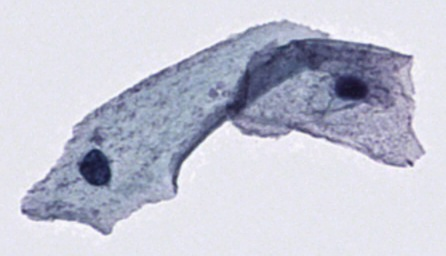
Touching or overlapping cells in a urine cytology slide.
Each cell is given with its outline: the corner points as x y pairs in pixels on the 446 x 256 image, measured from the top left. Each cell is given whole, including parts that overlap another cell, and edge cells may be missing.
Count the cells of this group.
Cells identified: 2 superficial squamous cells.
Superficial squamous epithelial cell at [229 101 229 119 243 134 280 138 292 132 304 132 339 146 353 148 389 166 411 166 425 154 413 128 413 58 409 54 394 52 382 46 345 42 320 32 309 32 298 40 260 51 237 84]
Superficial squamous epithelial cell at [303 28 291 22 253 26 141 80 105 103 74 128 65 144 62 157 48 175 37 182 21 200 21 211 31 220 72 220 88 224 102 234 109 234 117 221 144 204 175 198 179 168 198 143 217 130 229 118 233 120 253 100 267 94 279 82 304 67 305 56 298 44]